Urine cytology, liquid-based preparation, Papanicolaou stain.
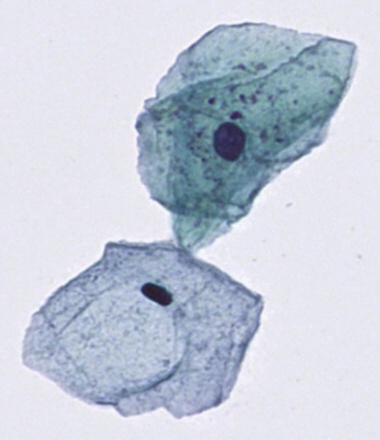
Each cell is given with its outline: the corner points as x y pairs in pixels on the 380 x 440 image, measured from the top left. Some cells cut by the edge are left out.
- [352 43 317 34 301 34 288 28 247 22 216 26 179 55 158 87 157 96 145 102 144 110 136 120 138 176 152 198 171 214 172 232 179 247 193 254 226 233 232 224 248 214 257 194 270 180 274 180 292 162 326 139 328 123 350 90 356 71 356 48]: superficial squamous epithelial cell
- [30 320 22 349 25 365 54 380 70 395 92 405 109 406 123 416 138 416 157 408 166 408 175 417 183 418 219 406 230 396 242 368 246 350 258 329 264 310 264 298 210 262 191 255 173 240 115 240 106 244 102 257 96 264 58 288]: superficial squamous epithelial cell
In this view: 2 superficial squamous cells.